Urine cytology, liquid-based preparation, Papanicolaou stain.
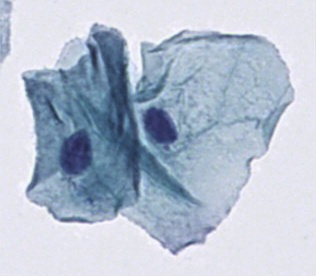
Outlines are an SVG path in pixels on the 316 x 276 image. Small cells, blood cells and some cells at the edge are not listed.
- d="M104 24L93 27L85 40L69 41L56 67L50 70H28L22 74L26 96L34 110L36 166L28 183L26 196L29 201L44 207L61 222H107L132 203L140 190V162L143 149L130 99L128 44L117 29Z": superficial squamous cell
- d="M261 34L180 31L161 44L141 41L144 75L136 86L129 79H124L100 100L98 141L94 154L71 180L80 201L90 208L114 214L139 225L171 255H178L185 249L205 244L237 205L252 178L251 164L267 153L281 113L296 100L288 64L276 44Z": superficial squamous cell
2 superficial squamous cells.